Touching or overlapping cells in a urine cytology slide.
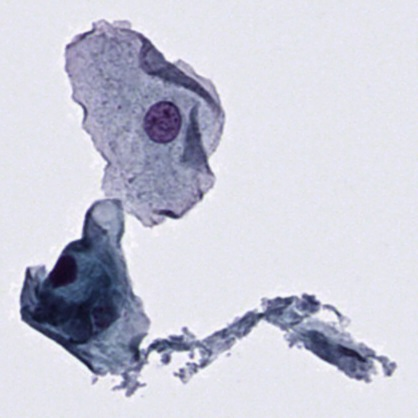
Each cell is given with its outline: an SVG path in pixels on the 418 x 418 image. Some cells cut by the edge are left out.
- d="M97 23L91 31L73 38L65 51V71L71 80V96L85 111L81 124L99 155L107 162L103 177L105 196L119 202L139 223L146 227H157L165 219L181 218L189 213L214 186L215 177L207 161L221 141L225 113L214 85L209 79L196 74L189 64L183 61H168L150 40L130 28L126 22Z": superficial squamous epithelial cell
- d="M101 199L88 208L83 223V235L63 249L54 268L48 271L40 265H33L26 269L20 313L29 327L58 342L95 374L131 373L138 370L145 360L141 343L149 332V318L142 300L135 295L121 249L125 211L117 201Z": superficial squamous epithelial cell
2 superficial squamous cells.